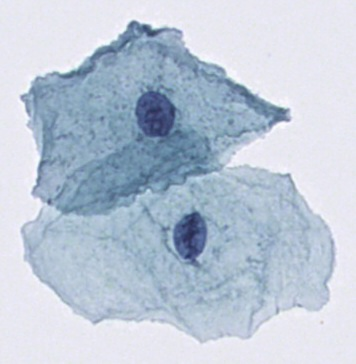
Papanicolaou-stained urine cytology from a healthy person.
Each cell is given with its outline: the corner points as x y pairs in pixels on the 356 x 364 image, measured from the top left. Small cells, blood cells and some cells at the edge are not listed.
1. Superficial squamous epithelial cell: [292 115 286 108 265 102 227 77 219 65 192 56 177 29 151 28 141 22 134 22 112 44 98 49 80 67 71 72 49 72 38 76 22 100 28 110 28 124 40 150 40 166 32 194 66 214 105 214 148 188 169 187 192 176 202 176 219 170 240 149 262 137 275 125 288 122]
2. Superficial squamous epithelial cell: [22 229 24 255 35 275 70 308 91 322 165 322 175 325 198 341 212 342 219 338 249 338 262 323 282 310 306 308 312 312 318 311 330 300 328 280 333 274 336 262 332 233 323 219 308 208 297 192 293 179 287 174 276 174 254 166 220 168 215 165 204 144 190 134 179 134 166 140 140 141 90 164 52 202 48 202 32 222 24 224]
In this view: 2 superficial squamous cells.